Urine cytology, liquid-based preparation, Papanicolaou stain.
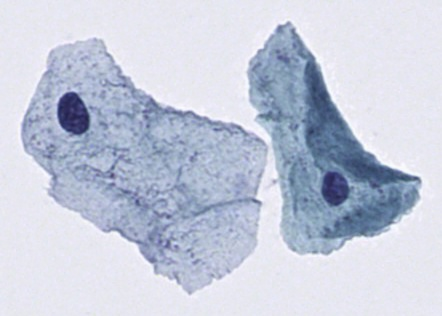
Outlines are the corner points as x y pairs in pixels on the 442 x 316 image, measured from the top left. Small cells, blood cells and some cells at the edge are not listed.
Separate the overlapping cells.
In this view: 2 superficial squamous cells.
- [283 22 277 26 247 66 249 100 257 111 258 124 266 129 273 144 273 161 281 192 279 232 295 253 333 254 355 236 377 236 401 220 418 202 421 180 412 174 389 169 360 145 333 104 321 70 298 36 293 23]: superficial squamous epithelial cell
- [62 44 53 49 47 57 47 69 21 126 21 139 26 152 51 176 49 196 69 210 77 211 102 230 121 234 137 244 159 276 179 282 191 294 235 270 257 243 257 227 261 216 257 189 269 158 269 146 265 140 235 123 207 118 191 110 180 110 156 102 137 89 125 76 105 44 98 38]: superficial squamous epithelial cell